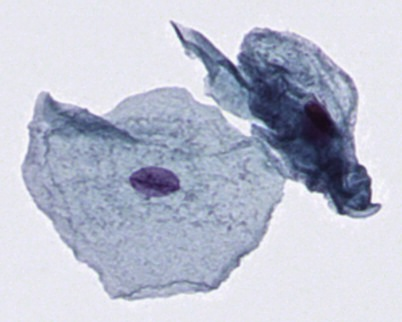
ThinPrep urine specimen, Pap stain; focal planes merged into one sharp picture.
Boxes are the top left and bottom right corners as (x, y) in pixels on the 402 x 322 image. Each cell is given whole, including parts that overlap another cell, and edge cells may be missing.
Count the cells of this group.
In this view: 2 superficial squamous cells.
Superficial squamous cells: (170, 21), (382, 220); (21, 87), (285, 301)